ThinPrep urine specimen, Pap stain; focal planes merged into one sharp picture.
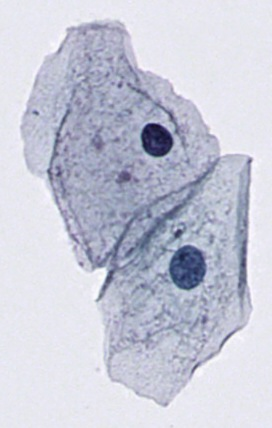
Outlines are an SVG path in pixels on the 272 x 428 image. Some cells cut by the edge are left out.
Superficial squamous cell at d="M116 20H96L70 28L62 46L43 62L22 121L26 163L34 174L46 178L72 241L74 256L84 270L122 266L137 257L160 225L177 216L189 205L202 184L215 171L220 158L217 138L204 124L197 107L174 92L164 78L136 66L130 36Z"
Superficial squamous cell at d="M248 154L219 157L199 178L159 205L154 212L132 220L112 250L110 269L96 299L106 330V371L114 382L124 384L138 395L150 398L161 406H168L176 398L195 369L218 354L229 337L248 324L252 314L248 288V193L252 159Z"
Cells identified: 2 superficial squamous cells.